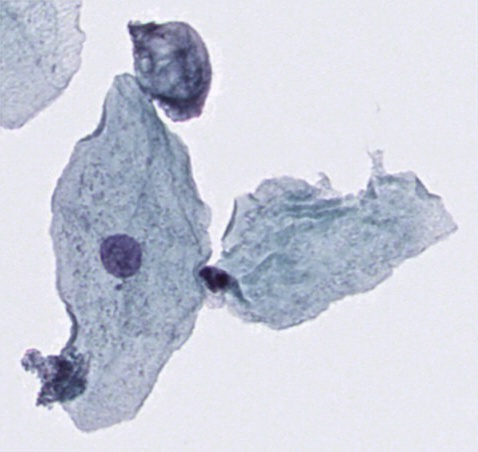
Touching or overlapping cells in a urine cytology slide.
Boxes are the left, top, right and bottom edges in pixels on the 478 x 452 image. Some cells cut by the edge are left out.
Superficial squamous cells: left=129, top=20, right=213, bottom=122; left=197, top=150, right=457, bottom=330; left=38, top=74, right=211, bottom=432
In this view: 3 superficial squamous cells.